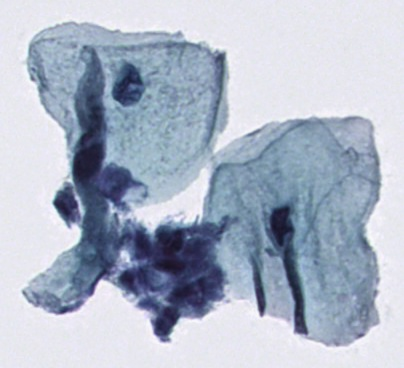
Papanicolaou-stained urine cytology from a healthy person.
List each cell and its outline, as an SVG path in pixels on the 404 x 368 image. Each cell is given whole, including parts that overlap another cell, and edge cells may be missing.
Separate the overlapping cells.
In this view: 3 superficial squamous cells.
Superficial squamous cell at d="M38 32L28 51V73L38 87L40 102L68 133L70 168L78 189L96 188L110 202L130 208H143L148 204L166 201L182 192L196 179L213 156L216 140L228 123V63L224 52L205 42H189L182 34L170 32H122L105 30L94 24L74 22L51 26Z"
Superficial squamous cell at d="M271 123L222 148L210 164V180L200 227L214 246L212 261L222 279L223 296L237 300L254 299L262 316L282 318L291 324L301 338L336 348L347 346L374 328L380 319L376 308L380 283L378 258L366 236V224L380 196V158L374 140V128L368 119L358 116L302 118Z"
Superficial squamous cell at d="M89 176L82 180L80 186L82 222L56 259L25 286L27 299L32 306L47 314L64 315L83 304L109 279L123 252L124 233L116 201L104 184Z"